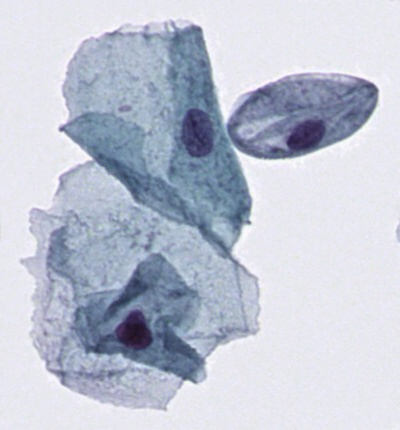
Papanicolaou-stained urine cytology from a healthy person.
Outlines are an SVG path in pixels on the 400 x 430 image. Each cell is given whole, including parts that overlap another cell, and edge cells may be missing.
Superficial squamous cell at d="M377 88L372 82L351 75H288L249 91L237 99L228 119L229 135L239 150L258 159L302 157L342 141L360 129L378 103Z"
Superficial squamous cell at d="M86 39L68 65L62 89L70 111V118L62 128L63 133L118 179L138 203L166 218L198 228L215 248L230 253L250 218L252 199L240 161L228 141L202 29L194 23L160 21L142 27L126 25L100 37Z"
Superficial squamous cell at d="M80 163L61 175L50 209H34L30 213V229L40 243L38 253L28 257L24 263L36 277L32 343L47 370L68 388L102 402L132 409H164L180 389L182 381L201 383L206 379V359L220 345L259 332L258 280L236 259L230 243L214 229L201 223L185 200L163 181L140 171L118 177L104 165L94 161Z"
Superficial squamous cell at d="M148 250L120 286L102 294H87L80 299L74 317L75 337L79 346L91 356H103L145 366L184 386H193L204 372L202 358L183 341L182 333L196 318L202 291L168 262L164 252L157 249Z"
In this view: 4 superficial squamous cells.